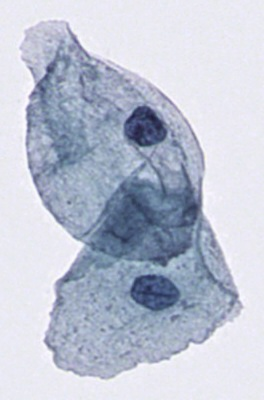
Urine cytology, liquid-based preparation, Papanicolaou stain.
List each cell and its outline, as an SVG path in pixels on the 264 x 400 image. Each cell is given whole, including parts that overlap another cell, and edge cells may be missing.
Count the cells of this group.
Cells identified: 2 superficial squamous cells.
Superficial squamous cell at d="M34 25L22 40L21 54L36 81L28 98L26 111V154L40 200L71 235L103 256L164 262L180 253L189 245L192 229L200 218V185L206 167L204 153L188 120L162 92L145 79L120 65L83 51L65 21L51 20Z"
Superficial squamous cell at d="M195 195L190 192L172 191L152 178H132L114 194L97 229L92 232L68 270L54 284L56 299L50 312V323L44 342L60 370L80 376L114 378L116 374L132 370L140 364L167 360L184 352L188 346L202 344L216 330L241 314L244 306L211 226L200 214V204Z"